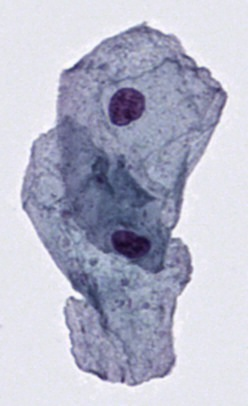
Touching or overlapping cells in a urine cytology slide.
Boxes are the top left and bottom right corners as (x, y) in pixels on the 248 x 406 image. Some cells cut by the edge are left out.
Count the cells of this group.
2 superficial squamous cells.
- (52, 23), (226, 271): superficial squamous cell
- (20, 121), (192, 385): superficial squamous cell